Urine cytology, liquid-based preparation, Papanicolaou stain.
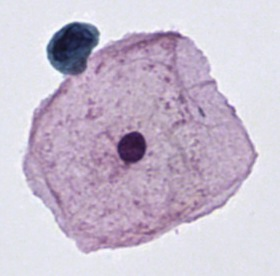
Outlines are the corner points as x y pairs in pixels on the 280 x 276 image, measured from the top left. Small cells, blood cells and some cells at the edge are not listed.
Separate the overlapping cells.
1 superficial squamous cell and 1 urothelial cell.
- [96 26 85 22 73 22 62 26 51 37 46 47 46 56 52 66 66 76 82 74 90 52 100 42]: urothelial cell
- [174 30 130 32 119 40 104 45 91 55 80 72 63 79 55 92 40 102 32 115 28 147 22 159 22 171 26 182 34 194 52 210 61 230 75 241 77 247 88 254 104 248 146 244 184 222 198 220 218 210 237 193 256 164 256 148 243 122 229 101 220 94 218 85 210 74 208 59 192 40]: superficial squamous cell